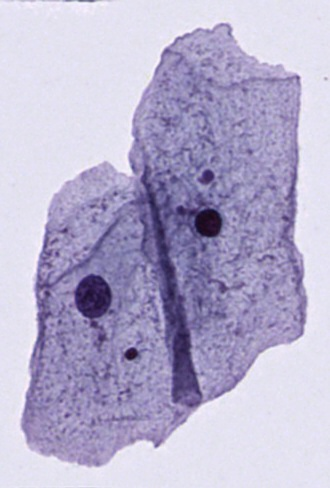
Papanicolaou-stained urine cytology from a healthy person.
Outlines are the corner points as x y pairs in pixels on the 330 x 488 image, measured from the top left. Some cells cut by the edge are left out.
1. Superficial squamous cell: [226 22 221 22 210 30 194 30 168 45 159 60 153 80 133 114 131 126 133 142 129 150 129 167 139 186 135 210 141 225 141 250 155 270 161 292 167 336 173 356 173 393 179 403 192 408 235 388 254 359 265 348 296 341 305 329 307 321 303 258 294 239 297 212 295 183 299 158 297 123 301 82 296 74 285 67 263 64 245 54 237 46 233 30]
2. Superficial squamous cell: [110 162 101 162 63 184 49 204 45 237 33 284 37 304 37 339 29 362 31 382 21 427 31 450 41 456 53 456 65 462 85 466 103 466 117 450 137 440 148 440 158 446 167 440 175 428 187 420 203 402 191 354 191 333 177 283 177 271 159 210 144 183 121 173]
Cells identified: 2 superficial squamous cells.